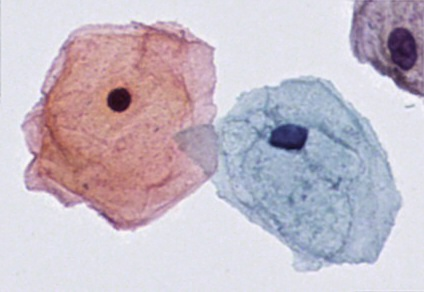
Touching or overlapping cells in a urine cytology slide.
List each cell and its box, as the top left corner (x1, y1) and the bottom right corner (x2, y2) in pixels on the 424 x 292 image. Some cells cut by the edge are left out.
1. Superficial squamous epithelial cell: x1=22, y1=20, x2=220, y2=230
2. Superficial squamous epithelial cell: x1=176, y1=76, x2=402, y2=272
Cells identified: 2 superficial squamous cells.